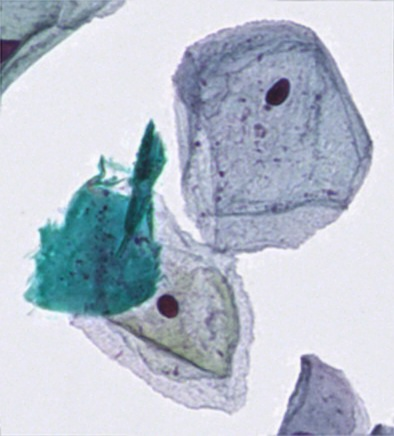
Papanicolaou-stained urine cytology from a healthy person.
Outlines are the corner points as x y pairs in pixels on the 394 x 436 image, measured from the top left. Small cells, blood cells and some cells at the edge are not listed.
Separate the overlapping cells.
Cells identified: 3 superficial squamous cells.
1. Superficial squamous epithelial cell: [294 22 261 20 213 32 183 52 179 68 173 76 173 115 185 213 202 239 220 251 241 254 264 248 300 247 348 207 371 167 371 137 337 65 316 33 309 27]
2. Superficial squamous epithelial cell: [151 187 132 181 130 195 124 194 119 188 118 177 107 161 103 160 102 173 87 180 71 198 64 222 62 224 51 222 42 228 41 246 35 254 35 273 25 290 27 301 45 310 56 310 74 316 102 316 127 310 147 300 159 284 161 276 159 246 153 237 149 217]
3. Superficial squamous epithelial cell: [108 208 92 226 70 269 69 307 73 325 98 342 111 357 123 362 155 389 177 403 226 414 238 414 245 404 249 409 250 372 258 352 260 335 251 310 250 287 241 270 236 247 192 231 179 208 166 199 155 198 149 203 121 202]